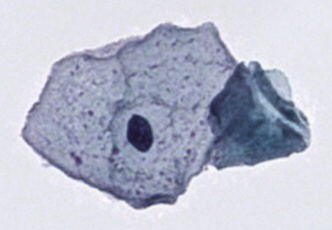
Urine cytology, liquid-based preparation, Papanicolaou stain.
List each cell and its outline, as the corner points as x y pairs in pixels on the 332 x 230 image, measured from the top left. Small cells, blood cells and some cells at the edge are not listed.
1. Superficial squamous cell: [214 23 204 23 198 27 166 23 140 37 127 37 106 43 98 49 70 53 52 66 38 101 28 112 21 131 23 139 41 158 68 176 114 199 120 199 134 209 175 204 192 178 211 164 220 147 242 143 251 136 258 110 258 96 249 69 234 59]
2. Superficial squamous cell: [282 71 265 71 258 62 250 61 242 63 232 73 226 87 214 99 208 111 208 120 214 133 214 143 208 154 211 166 220 169 248 167 273 159 284 159 306 151 310 146 310 123 296 107 290 93 290 83]
In this view: 2 superficial squamous cells.